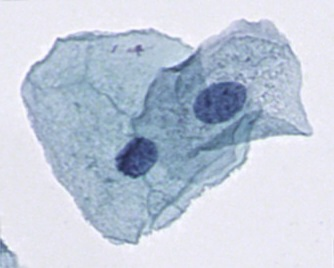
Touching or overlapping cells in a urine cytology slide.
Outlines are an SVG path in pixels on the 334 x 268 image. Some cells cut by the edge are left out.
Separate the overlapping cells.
Cells identified: 2 superficial squamous cells.
Superficial squamous epithelial cell at d="M269 20L236 21L208 38L181 62L159 72L151 82L135 122V134L152 147L159 165L171 176L189 184L210 186L217 178L216 160L232 148L247 146L251 141L262 138L312 135L313 129L299 96V60L282 33Z"
Superficial squamous epithelial cell at d="M150 28L117 34L88 30L64 36L53 44L42 60L32 65L21 86V98L31 128L43 146L46 160L55 177L75 198L87 222L115 244H137L147 233L169 227L206 188L221 183L247 158V142L229 137L216 120L213 107L205 96L207 76L196 52L185 41Z"